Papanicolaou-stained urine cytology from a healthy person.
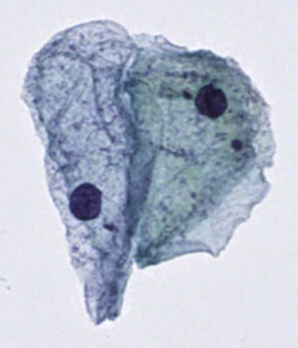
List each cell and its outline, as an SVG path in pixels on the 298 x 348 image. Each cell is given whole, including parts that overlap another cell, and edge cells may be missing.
Superficial squamous epithelial cell at d="M141 36L137 40V58L123 82V110L129 137L125 218L133 245V261L140 268H148L183 254L203 252L218 256L233 233L271 190L265 170L274 162L277 146L271 129L269 104L233 59L219 57L209 50H188L160 36Z"
Superficial squamous epithelial cell at d="M111 20H95L57 32L29 63L21 93L31 110L33 124L45 146V174L51 198L64 226L69 260L83 284L87 312L96 324L118 317L123 306V295L133 271V233L145 211L157 154L155 98L137 68L141 44L138 39L129 36L122 25Z"
In this view: 2 superficial squamous cells.